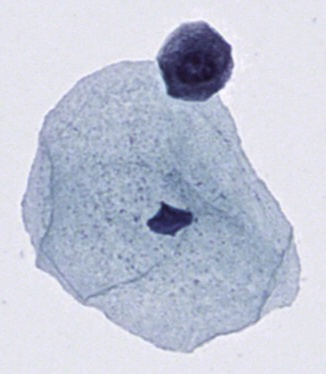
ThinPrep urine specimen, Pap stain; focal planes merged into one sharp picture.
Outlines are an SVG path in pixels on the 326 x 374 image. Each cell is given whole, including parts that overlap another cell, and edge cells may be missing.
1. Urothelial cell: d="M189 21L179 26L166 39L157 54V66L171 97L182 101H204L228 82L233 72V57L229 44L211 25L201 21Z"
2. Superficial squamous epithelial cell: d="M121 61L84 77L48 113L39 134V149L21 201L23 222L37 251L35 265L58 280L69 295L88 307L101 309L118 326L161 349L190 353L217 335L243 331L266 313L289 307L299 292L301 263L295 249L291 223L285 219L269 189L254 173L241 148L230 111L216 96L214 89L203 81L167 71L158 63Z"
In this view: 1 superficial squamous cell and 1 urothelial cell.